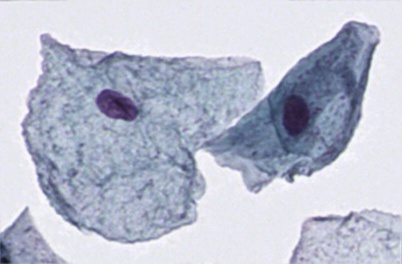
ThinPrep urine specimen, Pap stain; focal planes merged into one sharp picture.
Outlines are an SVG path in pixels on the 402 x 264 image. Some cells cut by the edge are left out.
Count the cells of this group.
Cells identified: 2 superficial squamous cells.
- d="M376 27L363 22H347L336 37L298 61L258 105L237 123L207 142L205 147L215 162L223 168L237 170L247 189L253 192L265 190L274 180L294 182L313 175L331 164L348 146L361 120L371 58L381 40V33Z": superficial squamous cell
- d="M43 34L41 74L37 84L27 95L29 112L21 123L25 145L37 168L39 186L53 208L79 230L97 234L113 242H146L176 228L193 224L197 219V202L207 189L205 179L196 166L195 152L207 148L230 125L261 102L265 92V75L261 64L245 56L161 58L134 56L123 52L107 54L97 50H76L65 46L49 34Z": superficial squamous cell